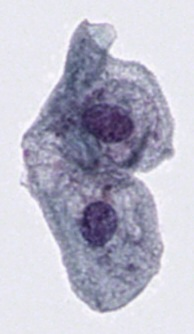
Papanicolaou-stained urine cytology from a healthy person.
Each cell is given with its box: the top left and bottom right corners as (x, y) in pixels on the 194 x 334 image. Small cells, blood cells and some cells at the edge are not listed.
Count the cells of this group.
In this view: 2 superficial squamous cells.
- (25, 21), (175, 189): superficial squamous epithelial cell
- (21, 99), (163, 313): superficial squamous epithelial cell